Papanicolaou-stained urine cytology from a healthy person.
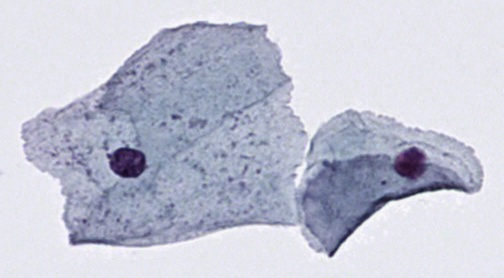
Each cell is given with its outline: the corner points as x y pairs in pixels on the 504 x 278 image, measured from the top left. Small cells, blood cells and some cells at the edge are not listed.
1. Superficial squamous cell: [263 25 218 25 198 21 162 29 154 39 138 49 104 85 66 107 46 109 23 125 20 133 27 159 38 169 56 177 62 185 66 200 62 218 73 245 98 243 122 247 151 247 201 237 238 225 302 223 296 173 308 146 308 131 290 105 292 80 282 70 280 47 268 39]
2. Superficial squamous cell: [302 230 311 246 325 255 332 255 366 219 380 211 386 203 429 191 478 193 484 181 484 169 475 150 462 141 438 132 406 127 392 117 372 111 348 109 328 119 312 137 308 149 308 165 298 188]
Cells identified: 2 superficial squamous cells.